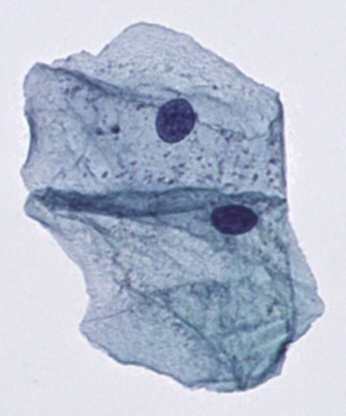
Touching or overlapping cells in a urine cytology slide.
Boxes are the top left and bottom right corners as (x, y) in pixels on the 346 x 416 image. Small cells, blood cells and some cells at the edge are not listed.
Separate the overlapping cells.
Cells identified: 2 superficial squamous cells.
Superficial squamous cell at (21, 22), (287, 218)
Superficial squamous cell at (23, 188), (325, 394)